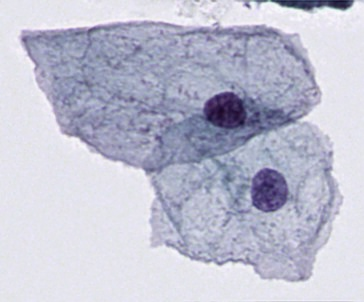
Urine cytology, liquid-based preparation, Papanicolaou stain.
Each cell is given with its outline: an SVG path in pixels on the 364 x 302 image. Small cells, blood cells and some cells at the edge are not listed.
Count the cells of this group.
2 superficial squamous cells.
1. Superficial squamous epithelial cell: d="M20 35L21 44L36 65V82L52 105L61 131L70 137H77L100 156L150 173L169 165L194 163L224 153L254 136L304 119L322 97L312 61L300 37L266 25L184 27L160 21H117L74 29H26Z"
2. Superficial squamous epithelial cell: d="M170 125L146 165L150 185L156 193L150 207V244L156 248L175 249L189 259L214 265H250L261 278L269 281H308L312 276L317 253L330 239L334 217L343 203L342 193L332 171L334 155L329 137L309 121L290 119L274 111H257L230 99L214 100L200 113Z"